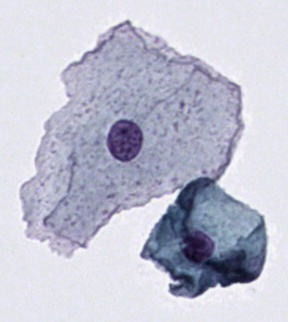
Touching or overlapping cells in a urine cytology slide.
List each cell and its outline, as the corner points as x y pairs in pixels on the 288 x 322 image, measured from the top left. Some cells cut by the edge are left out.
Superficial squamous epithelial cell at [132 21 126 21 124 25 99 35 93 49 85 52 81 60 66 68 60 75 69 101 46 121 45 136 37 151 36 175 22 187 23 217 28 223 28 237 31 240 50 243 57 254 67 259 74 257 78 250 87 248 117 214 150 205 153 200 173 195 177 189 196 190 208 187 228 166 246 128 243 119 242 85 226 79 198 58 176 54 162 38 153 33 139 31]
Superficial squamous epithelial cell at [210 179 198 179 185 186 151 231 140 254 169 277 169 291 183 299 195 299 210 289 225 289 252 283 259 277 266 261 268 231 265 219 256 209 234 199]
2 superficial squamous cells.